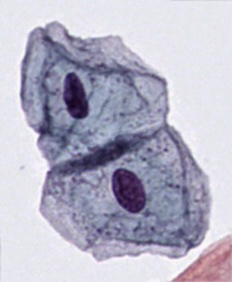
Papanicolaou-stained urine cytology from a healthy person.
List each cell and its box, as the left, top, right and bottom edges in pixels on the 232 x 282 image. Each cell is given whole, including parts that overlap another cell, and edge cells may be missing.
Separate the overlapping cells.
Cells identified: 2 superficial squamous cells.
- left=20, top=22, right=170, bottom=173: superficial squamous epithelial cell
- left=38, top=121, right=212, bottom=261: superficial squamous epithelial cell